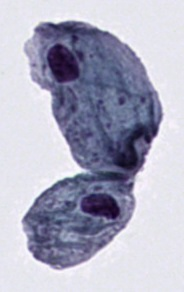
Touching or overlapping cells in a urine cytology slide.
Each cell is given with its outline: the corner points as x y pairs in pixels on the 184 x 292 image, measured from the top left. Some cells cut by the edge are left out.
Superficial squamous cell at [43 22 35 27 24 51 30 61 32 80 52 94 52 112 72 150 73 158 90 172 132 178 144 165 162 122 160 98 150 84 150 78 140 58 114 34 96 29 86 22]
Superficial squamous cell at [132 176 120 170 81 172 71 178 64 178 41 193 22 220 30 254 50 267 67 270 82 264 108 246 126 228 136 208]
2 superficial squamous cells.